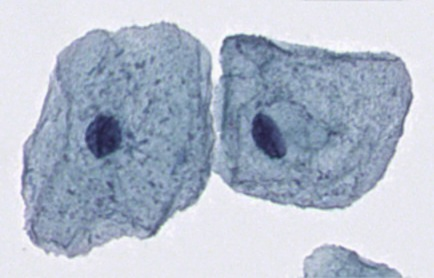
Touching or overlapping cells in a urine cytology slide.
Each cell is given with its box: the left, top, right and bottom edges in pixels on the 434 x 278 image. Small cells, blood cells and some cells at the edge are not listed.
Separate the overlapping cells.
In this view: 2 superficial squamous cells.
Superficial squamous cell at left=211, top=35, right=413, bottom=209
Superficial squamous cell at left=21, top=21, right=215, bottom=257